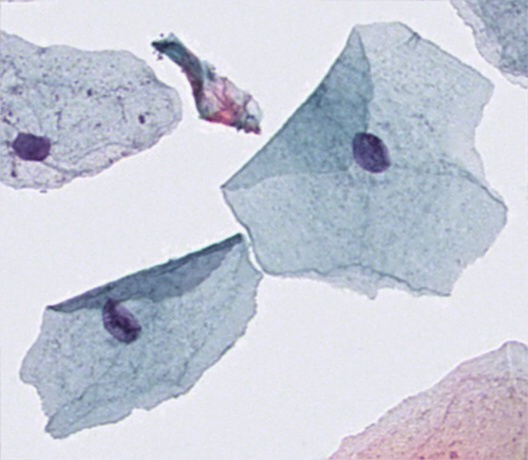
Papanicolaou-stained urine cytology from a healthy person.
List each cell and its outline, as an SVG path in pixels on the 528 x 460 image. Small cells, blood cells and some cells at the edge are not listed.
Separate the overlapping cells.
3 superficial squamous cells.
Superficial squamous epithelial cell at d="M0 40V178L4 186L49 192L74 179L91 177L127 156L150 148L175 129L184 116V106L176 91L160 81L145 63L125 50L84 52L59 44L41 48L11 34L3 35Z"
Superficial squamous epithelial cell at d="M359 24L353 28L343 51L311 97L261 150L223 184L221 195L236 220L247 230L256 264L266 274L282 278L320 280L337 288H348L369 298H374L384 288H396L414 296H447L452 292L463 269L485 253L498 232L504 228L508 218L506 204L489 186L474 146L475 129L481 120L484 106L492 95L493 85L478 71L418 36L404 23Z"
Superficial squamous epithelial cell at d="M244 234L232 235L222 242L182 258L124 276L120 280L45 308L40 336L20 366V378L37 390L48 418V435L66 438L78 430L113 424L126 418L136 408L150 410L164 400L185 394L206 369L232 348L257 313L256 293L262 279L261 272L250 258V246Z"